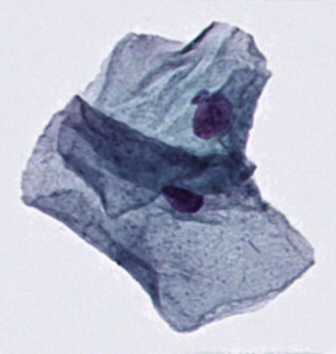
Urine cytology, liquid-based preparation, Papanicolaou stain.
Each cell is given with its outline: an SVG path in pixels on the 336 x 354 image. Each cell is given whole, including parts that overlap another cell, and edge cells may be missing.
Superficial squamous cell at d="M248 33L230 24L213 23L197 38L187 43H178L173 39L147 33H128L123 36L84 93V99L75 97L68 107L70 123L86 145L95 167L106 175L148 191L184 187L207 197L223 195L248 182L254 172V165L246 159L244 151L258 99L270 78L266 60Z"
Superficial squamous cell at d="M22 173L20 197L24 203L58 219L76 235L122 265L149 293L160 317L178 333H191L224 317L262 309L289 288L314 263V251L308 241L280 211L260 196L252 179V167L248 162L202 161L140 134L132 127L92 108L82 97H73L63 110L52 117L40 135Z"
Cells identified: 2 superficial squamous cells.